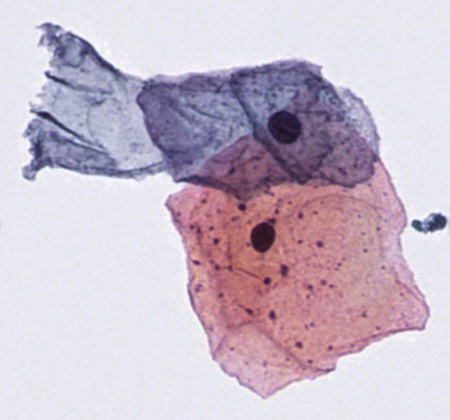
Urine cytology, liquid-based preparation, Papanicolaou stain.
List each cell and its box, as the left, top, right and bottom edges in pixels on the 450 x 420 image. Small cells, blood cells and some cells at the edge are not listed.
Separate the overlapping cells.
Cells identified: 2 superficial squamous cells.
1. Superficial squamous cell: left=137, top=60, right=381, bottom=200
2. Superficial squamous cell: left=165, top=132, right=429, bottom=398